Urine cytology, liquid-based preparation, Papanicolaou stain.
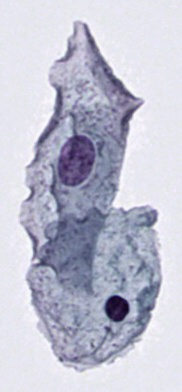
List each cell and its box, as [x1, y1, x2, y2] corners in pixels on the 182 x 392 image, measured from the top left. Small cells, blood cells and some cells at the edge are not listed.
1. Superficial squamous cell: [19, 22, 143, 282]
2. Superficial squamous cell: [27, 206, 163, 372]
In this view: 2 superficial squamous cells.